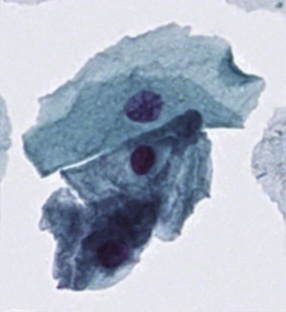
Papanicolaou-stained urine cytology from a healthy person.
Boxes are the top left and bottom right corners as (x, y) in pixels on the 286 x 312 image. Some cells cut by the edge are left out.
Superficial squamous cells: (23, 22), (267, 176); (63, 112), (213, 242); (39, 188), (155, 290)
In this view: 3 superficial squamous cells.